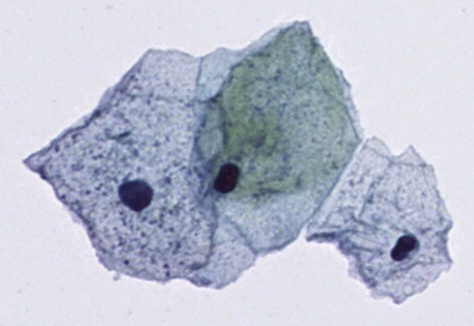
Papanicolaou-stained urine cytology from a healthy person.
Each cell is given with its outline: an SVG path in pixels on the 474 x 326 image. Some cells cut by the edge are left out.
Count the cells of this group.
In this view: 3 superficial squamous cells.
1. Superficial squamous epithelial cell: d="M306 21H294L272 29L243 51L218 49L197 61V87L191 100V174L195 210L193 224L185 244L195 258V264L187 276L200 287L221 289L238 278L259 256L275 253L292 242L331 195L363 141V130L354 107L351 87L340 70L330 62L325 49L315 39Z"
2. Superficial squamous epithelial cell: d="M149 49L118 84L103 93L98 107L91 115L73 123L45 149L29 155L23 164L53 187L57 199L65 205L73 219L87 229L93 249L107 269L158 283H165L176 277H185L195 282L209 267L215 252L219 227V190L229 167L231 122L221 97L204 85L203 65L199 58L175 49Z"
3. Superficial squamous epithelial cell: d="M372 137L364 142L340 174L335 187L329 191L306 225L303 236L311 243L334 246L348 260L349 275L365 284L375 299L403 303L424 292L437 277L451 268L453 261L447 249V237L451 232L453 219L439 193L433 167L413 149L392 155L384 142Z"